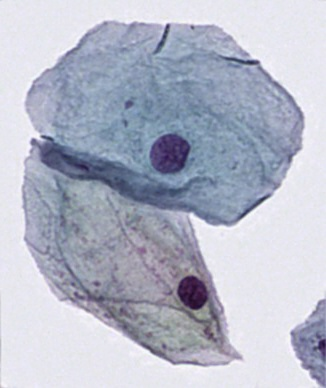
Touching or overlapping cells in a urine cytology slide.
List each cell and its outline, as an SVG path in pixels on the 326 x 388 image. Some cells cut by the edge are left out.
- d="M37 76L25 98V110L40 135L37 139V150L48 165L69 178L93 180L109 185L135 202L165 210L191 212L216 226L237 224L244 215L274 193L289 172L291 162L303 143L304 116L290 93L279 82H275L256 59L238 47L231 36L216 26L103 22L86 33L78 45L53 67Z": superficial squamous epithelial cell
- d="M33 139L30 154L25 161L21 188L25 212V242L51 292L169 363L226 366L237 362L241 356L231 346L227 336L225 310L197 244L193 222L187 210L121 164L73 152L47 138Z": superficial squamous epithelial cell
Cells identified: 2 superficial squamous cells.